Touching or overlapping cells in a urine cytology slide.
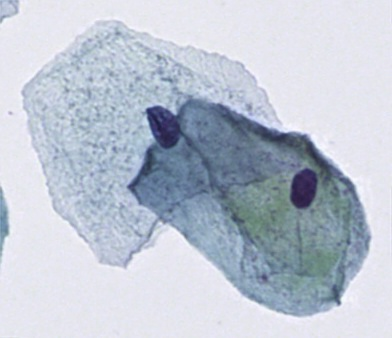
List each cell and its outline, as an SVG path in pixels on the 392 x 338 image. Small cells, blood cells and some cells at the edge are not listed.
- d="M100 21L84 31L68 49L52 59L35 78L27 82L22 90V99L28 116V132L42 163L55 211L76 229L100 262L111 267H126L135 254L154 245L161 221L171 222L182 205L190 199L223 187H239L263 178L280 155V132L267 95L254 77L237 61L215 53H204L195 47H179L148 33L129 29L120 21Z": superficial squamous cell
- d="M162 121L153 145L132 181V193L136 199L181 232L208 261L220 269L238 291L256 303L293 317H311L338 306L347 285L360 271L372 239L366 213L351 180L316 149L306 133L280 132L213 102L194 99L183 104L172 117Z": superficial squamous cell
In this view: 2 superficial squamous cells.